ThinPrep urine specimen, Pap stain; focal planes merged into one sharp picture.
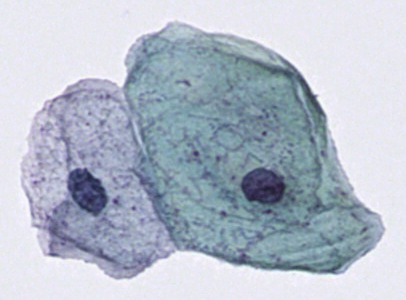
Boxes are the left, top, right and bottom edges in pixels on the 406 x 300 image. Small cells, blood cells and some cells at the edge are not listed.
- left=123, top=22, right=383, bottom=274: superficial squamous cell
- left=21, top=78, right=189, bottom=280: superficial squamous cell
Cells identified: 2 superficial squamous cells.